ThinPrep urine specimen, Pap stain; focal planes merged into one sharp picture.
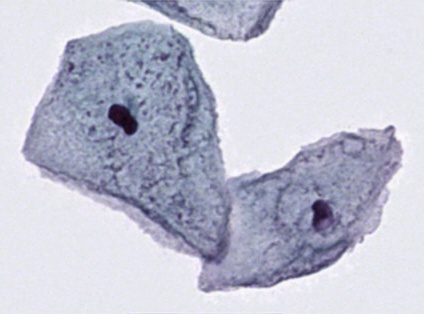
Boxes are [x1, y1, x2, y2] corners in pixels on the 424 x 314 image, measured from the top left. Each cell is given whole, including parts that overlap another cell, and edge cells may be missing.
- [22, 21, 230, 263]: superficial squamous cell
- [190, 129, 402, 293]: superficial squamous cell
2 superficial squamous cells.